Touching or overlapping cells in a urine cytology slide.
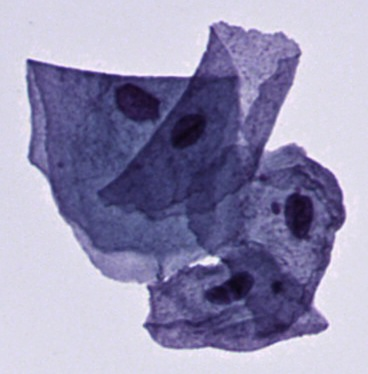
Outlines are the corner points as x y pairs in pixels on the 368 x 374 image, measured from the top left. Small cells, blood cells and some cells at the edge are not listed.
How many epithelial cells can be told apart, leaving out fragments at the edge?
4 superficial squamous cells.
- [287 34 267 34 251 27 220 20 212 21 210 43 205 57 182 88 172 112 114 183 102 190 102 200 107 204 125 207 153 221 183 216 197 208 214 207 223 202 245 177 263 163 263 154 272 136 280 107 301 67 299 48]: superficial squamous cell
- [220 40 212 39 209 42 199 69 190 78 129 77 59 67 32 59 26 62 26 84 32 126 28 159 50 181 52 199 58 213 69 223 90 260 112 279 150 283 164 277 164 264 170 259 179 258 184 263 199 259 200 251 205 253 208 250 206 223 212 216 215 205 222 195 241 185 256 169 260 153 242 142 242 83 229 49]: superficial squamous cell
- [228 147 207 164 186 189 184 209 207 252 234 270 248 274 255 280 257 288 270 293 284 306 304 307 312 301 316 286 330 263 334 237 346 219 346 208 339 183 332 173 310 159 296 143 266 153 258 153 242 145]: superficial squamous cell
- [330 325 312 305 312 294 283 274 268 253 258 247 242 247 230 259 224 259 220 263 194 265 167 281 151 284 150 313 144 327 158 345 168 349 211 348 231 353 252 353 280 341 321 334]: superficial squamous cell